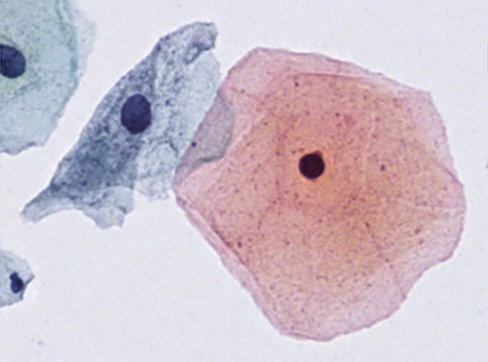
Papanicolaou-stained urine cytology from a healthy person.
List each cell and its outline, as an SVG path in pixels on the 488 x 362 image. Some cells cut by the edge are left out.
- d="M214 24L197 21L163 36L147 57L110 89L81 133L78 143L60 161L49 186L25 207L22 212L24 221L32 223L54 211L79 209L101 228L111 229L119 226L132 211L136 194L150 201H162L174 193L176 185L187 174L221 158L234 138L236 109L224 87L222 68L214 54L218 29Z": superficial squamous cell
- d="M257 47L243 56L221 82L212 107L178 163L172 181V192L188 221L214 249L230 275L249 292L279 334L290 339L328 343L337 337L371 327L394 314L404 303L413 284L426 270L452 257L462 237L466 220L464 187L454 170L445 123L427 92L400 85L382 73L368 71L353 63L330 59L318 53H292L286 49Z": superficial squamous cell
Cells identified: 2 superficial squamous cells.